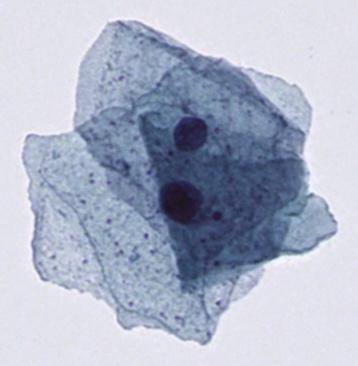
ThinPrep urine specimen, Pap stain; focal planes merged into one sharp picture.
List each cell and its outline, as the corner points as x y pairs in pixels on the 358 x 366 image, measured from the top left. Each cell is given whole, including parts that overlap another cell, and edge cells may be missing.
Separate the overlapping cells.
Cells identified: 3 superficial squamous cells.
Superficial squamous epithelial cell at [111 22 87 51 79 67 75 130 93 157 106 169 116 193 136 210 149 218 159 220 164 225 183 270 190 274 201 273 210 268 226 248 240 242 255 226 277 213 293 209 303 198 307 190 307 172 301 153 313 117 311 107 298 87 278 77 239 69 225 59 199 55 171 36 138 21]
Superficial squamous epithelial cell at [208 54 194 55 142 90 134 102 140 131 157 169 160 198 168 232 178 254 182 282 236 267 258 265 273 260 282 261 302 254 333 239 339 226 338 218 330 208 305 187 302 173 306 138 299 126 272 108 257 82 232 64]
Superficial squamous epithelial cell at [28 136 23 143 23 164 29 175 29 199 35 215 35 231 31 241 33 265 43 281 56 283 73 291 83 291 110 305 119 325 124 329 163 329 183 340 207 345 215 333 221 313 257 285 263 276 261 266 286 252 285 247 294 219 312 200 325 206 323 199 309 193 309 171 303 159 292 155 245 155 229 151 208 136 195 115 175 105 154 105 139 113 125 107 113 107 83 120 70 133]